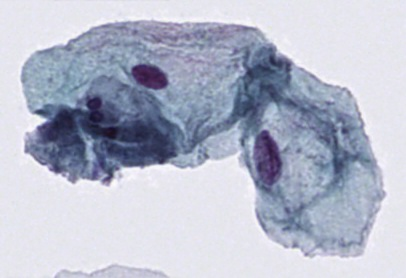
ThinPrep urine specimen, Pap stain; focal planes merged into one sharp picture.
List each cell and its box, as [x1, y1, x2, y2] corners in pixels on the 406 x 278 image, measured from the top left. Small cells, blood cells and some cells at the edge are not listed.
Superficial squamous cells: [21, 21, 293, 169]; [235, 55, 385, 257]
Cells identified: 2 superficial squamous cells.